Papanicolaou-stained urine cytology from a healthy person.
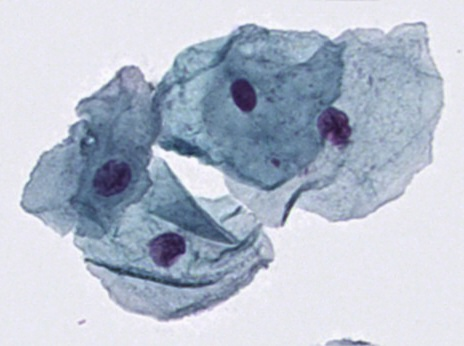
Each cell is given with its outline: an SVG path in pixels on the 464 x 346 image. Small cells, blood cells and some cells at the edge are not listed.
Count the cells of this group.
Cells identified: 4 superficial squamous cells.
- d="M249 23L232 31L229 37L210 39L190 46L180 53L156 89L154 142L166 151L191 157L220 169L228 179V186L235 197L255 211L263 222L271 227H278L285 222L306 173L326 145L322 117L338 98L344 61L334 43L319 32L264 29Z": superficial squamous cell
- d="M427 26L420 21L402 23L388 33L369 28L348 29L320 47L306 62L265 80L248 115L249 137L237 159V174L266 191L288 189L291 194L292 207L317 213L328 221L360 219L399 198L406 191L411 178L434 159L432 140L444 105V82L431 58Z": superficial squamous cell
- d="M135 65L123 67L98 93L79 102L76 106L78 121L71 125L64 141L40 157L20 197L21 207L57 233H76L85 239L101 237L118 225L125 208L145 191L148 184L146 171L151 163L154 139L160 128V109L155 91Z": superficial squamous cell
- d="M155 159L147 168L128 176L114 191L90 188L80 197L74 242L83 253L89 271L99 278L110 297L122 309L160 321H178L209 311L242 290L259 270L271 263L274 251L271 241L262 229V222L248 207L230 197H222L209 203L195 200L168 163L163 159Z": superficial squamous cell